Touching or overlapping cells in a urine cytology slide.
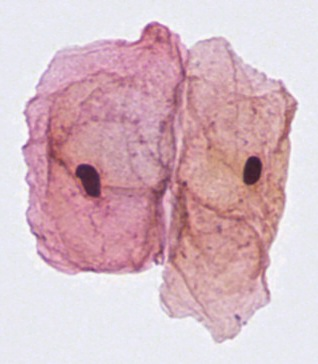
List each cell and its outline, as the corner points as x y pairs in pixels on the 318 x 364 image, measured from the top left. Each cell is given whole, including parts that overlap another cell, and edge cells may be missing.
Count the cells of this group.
2 superficial squamous cells.
- [158 22 147 25 137 40 95 40 82 46 62 48 51 60 33 97 23 108 29 138 21 149 27 163 25 183 29 192 25 220 37 242 38 255 43 262 61 274 140 274 163 262 169 238 167 197 171 190 173 166 177 160 179 146 177 122 183 109 187 48 178 35]: superficial squamous cell
- [214 36 195 43 185 53 183 78 177 90 173 112 167 121 168 132 175 138 177 148 169 168 168 189 163 197 163 283 159 290 159 302 163 312 171 318 195 320 208 329 215 341 226 342 241 332 255 312 271 302 271 291 267 282 267 270 271 261 269 251 279 232 287 206 291 126 299 105 283 82 273 80 243 61 229 40]: superficial squamous cell